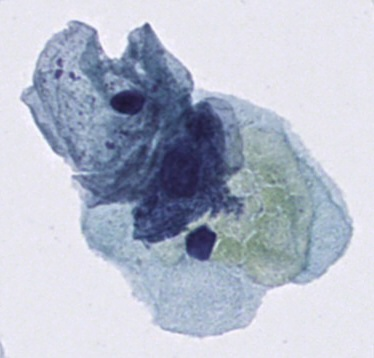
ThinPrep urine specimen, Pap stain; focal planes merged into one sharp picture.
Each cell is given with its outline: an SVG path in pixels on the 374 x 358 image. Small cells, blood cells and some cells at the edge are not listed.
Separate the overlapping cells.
Cells identified: 3 superficial squamous cells.
- d="M71 21L66 28L51 37L42 49L35 65L33 84L22 93L21 100L30 109L37 127L53 151L65 159L75 172V185L81 194L95 203L141 201L153 189L159 175L161 144L179 128L191 106L193 81L189 71L162 46L150 25L133 29L127 37V49L123 55L112 59L101 47V41L93 28L81 21Z": superficial squamous cell
- d="M237 155L222 128L211 115L203 111H187L162 131L151 153L145 159L128 163L109 173L77 177L73 185L84 202L91 205L134 203L133 227L136 236L149 243H158L175 236L223 203L225 185L237 167Z": superficial squamous cell
- d="M219 93L201 96L181 115L166 124L146 158L131 161L117 170L75 175L73 185L83 200L81 230L88 246L121 271L133 296L150 309L156 326L170 333L191 337H214L247 326L253 321L267 290L289 283L304 285L315 281L344 254L353 235L351 216L342 192L313 159L291 125L272 111L241 98Z": superficial squamous cell